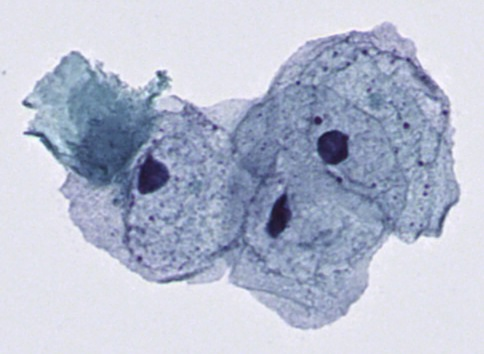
ThinPrep urine specimen, Pap stain; focal planes merged into one sharp picture.
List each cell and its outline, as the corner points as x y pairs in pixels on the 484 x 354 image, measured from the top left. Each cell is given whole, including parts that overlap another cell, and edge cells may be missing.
1. Superficial squamous epithelial cell: [306 43 279 69 268 92 251 103 245 119 235 131 232 148 236 169 256 183 263 183 274 176 279 177 284 190 294 202 308 206 330 205 406 243 414 243 422 237 441 236 448 211 460 199 460 185 454 176 452 163 454 129 450 119 450 102 419 63 414 43 401 38 395 26 390 23 383 23 372 31 350 31]
2. Superficial squamous epithelial cell: [92 123 83 139 78 168 74 172 82 184 68 198 70 219 82 231 84 239 111 254 151 283 185 281 203 285 224 277 239 259 248 229 266 210 280 187 277 166 278 143 272 126 272 115 266 104 260 99 228 99 211 107 200 107 180 97 166 95 151 100 138 111 115 113]
3. Superficial squamous epithelial cell: [289 85 240 121 236 127 223 219 222 255 228 264 229 279 234 286 250 292 298 328 325 330 339 321 351 303 369 290 371 264 391 237 408 204 410 184 397 163 386 130 379 119 338 98 321 85]
Cells identified: 3 superficial squamous cells.